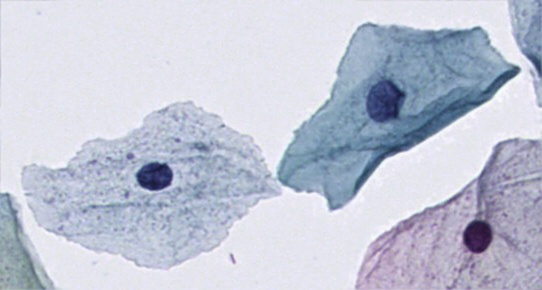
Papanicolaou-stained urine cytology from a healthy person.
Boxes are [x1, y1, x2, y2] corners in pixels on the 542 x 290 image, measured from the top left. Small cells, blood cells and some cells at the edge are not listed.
Superficial squamous cells: [277, 23, 523, 209]; [21, 101, 281, 269]; [357, 139, 542, 289]
Cells identified: 3 superficial squamous cells.